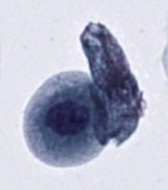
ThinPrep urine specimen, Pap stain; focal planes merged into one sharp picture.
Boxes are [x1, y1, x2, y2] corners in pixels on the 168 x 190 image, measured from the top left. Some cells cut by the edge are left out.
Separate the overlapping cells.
2 superficial squamous cells.
Superficial squamous cells: [80, 23, 146, 145]; [22, 71, 110, 167]